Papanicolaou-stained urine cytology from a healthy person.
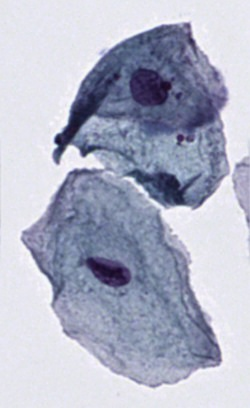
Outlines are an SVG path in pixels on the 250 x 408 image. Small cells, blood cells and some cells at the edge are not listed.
- d="M188 23L180 22L151 28L143 34L123 40L99 60L79 86L68 124L53 140L54 161L60 159L62 151L67 147H76L85 156L95 158L109 172L136 179L152 199L169 208H197L221 186L229 170L227 140L219 112L227 103L229 94L221 72L211 65L205 52L197 46Z": superficial squamous cell
- d="M68 173L43 216L23 230L21 235L22 242L53 286L51 306L61 320L64 332L112 372L146 386L177 384L200 368L219 366L223 361V354L213 324L191 288V254L179 236L170 229L158 208L128 180L92 168H81Z": superficial squamous cell
2 superficial squamous cells.